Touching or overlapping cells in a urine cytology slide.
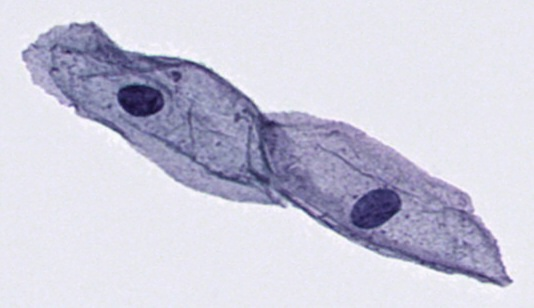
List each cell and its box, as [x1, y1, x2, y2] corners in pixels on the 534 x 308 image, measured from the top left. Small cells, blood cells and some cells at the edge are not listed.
Superficial squamous epithelial cell at [23, 22, 289, 206]
Superficial squamous epithelial cell at [257, 112, 511, 288]
2 superficial squamous cells.